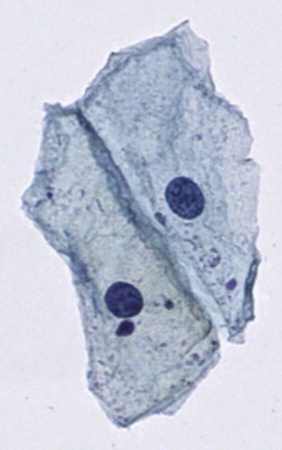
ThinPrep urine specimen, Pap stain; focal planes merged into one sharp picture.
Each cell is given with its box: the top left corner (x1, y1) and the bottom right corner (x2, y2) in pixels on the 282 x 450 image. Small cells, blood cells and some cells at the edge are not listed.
Superficial squamous cell at x1=45, y1=23, x2=263, y2=345
Superficial squamous cell at x1=21, y1=103, x2=221, y2=427
Cells identified: 2 superficial squamous cells.